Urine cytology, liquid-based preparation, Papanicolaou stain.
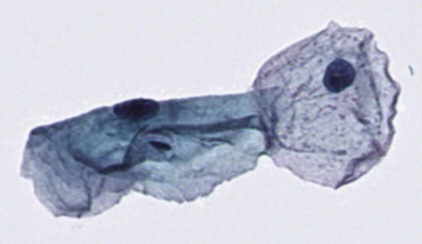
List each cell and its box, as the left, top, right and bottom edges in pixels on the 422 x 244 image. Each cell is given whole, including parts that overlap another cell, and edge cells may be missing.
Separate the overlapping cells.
In this view: 2 superficial squamous cells.
Superficial squamous epithelial cell at left=253, top=22, right=401, bottom=188
Superficial squamous epithelial cell at left=21, top=88, right=291, bottom=218